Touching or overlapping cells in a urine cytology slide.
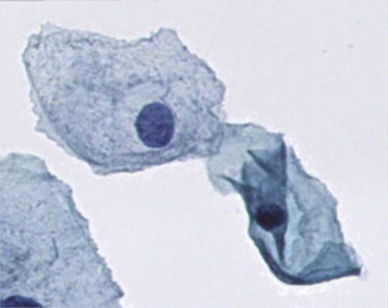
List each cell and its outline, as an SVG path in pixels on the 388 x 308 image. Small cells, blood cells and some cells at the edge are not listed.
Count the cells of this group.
2 superficial squamous cells.
- d="M29 38L22 62L30 78V100L37 118V130L84 161L96 174H125L167 162L198 158L208 160L221 147L226 128V113L222 103L226 92L224 85L210 66L193 55L172 29L162 28L149 38L118 40L93 32L67 30L45 24L42 30Z": superficial squamous epithelial cell
- d="M222 126L214 149L206 160V172L211 184L220 193L241 196L248 208L250 238L275 277L282 283L292 286H315L340 278L360 276L363 272L362 262L351 245L344 240L338 222L336 198L320 180L304 170L283 137L256 124Z": superficial squamous epithelial cell